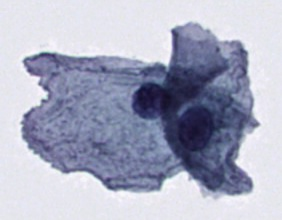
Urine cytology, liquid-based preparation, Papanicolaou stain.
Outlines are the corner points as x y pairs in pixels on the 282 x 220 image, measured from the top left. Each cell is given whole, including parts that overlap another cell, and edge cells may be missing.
1. Superficial squamous cell: [177 26 173 31 171 66 157 96 157 113 165 139 205 197 251 194 253 180 237 162 244 140 259 128 259 122 253 114 246 48 237 40 215 40 196 24]
2. Superficial squamous cell: [25 58 25 70 38 79 46 93 46 99 28 111 22 121 21 133 28 147 61 172 85 170 113 192 155 192 165 181 183 170 181 150 185 141 185 129 181 122 183 106 197 93 200 83 173 72 164 64 147 64 116 56 75 58 54 52 42 52]
Cells identified: 2 superficial squamous cells.